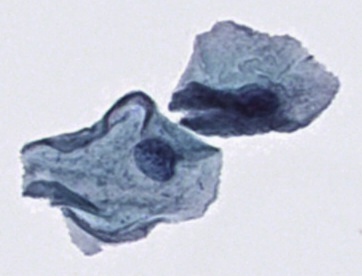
ThinPrep urine specimen, Pap stain; focal planes merged into one sharp picture.
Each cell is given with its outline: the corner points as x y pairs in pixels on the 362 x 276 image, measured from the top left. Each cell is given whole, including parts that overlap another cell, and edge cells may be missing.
- [169 106 173 112 181 114 181 123 185 128 198 134 219 138 251 136 266 132 287 134 311 124 339 92 339 82 335 75 324 69 293 37 287 34 270 36 237 22 223 20 196 38 193 55 169 100]: superficial squamous epithelial cell
- [141 90 125 95 110 107 102 119 90 127 61 136 33 140 27 143 21 152 23 196 41 198 56 206 67 221 73 242 89 254 97 254 107 244 136 242 161 222 195 220 207 212 219 195 223 152 167 119 157 108 155 100]: superficial squamous epithelial cell
Cells identified: 2 superficial squamous cells.